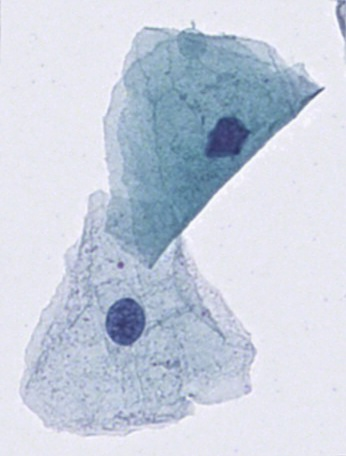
ThinPrep urine specimen, Pap stain; focal planes merged into one sharp picture.
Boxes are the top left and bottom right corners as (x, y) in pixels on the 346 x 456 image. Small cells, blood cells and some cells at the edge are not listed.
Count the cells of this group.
2 superficial squamous cells.
1. Superficial squamous epithelial cell: (103, 28), (321, 264)
2. Superficial squamous epithelial cell: (19, 192), (257, 436)